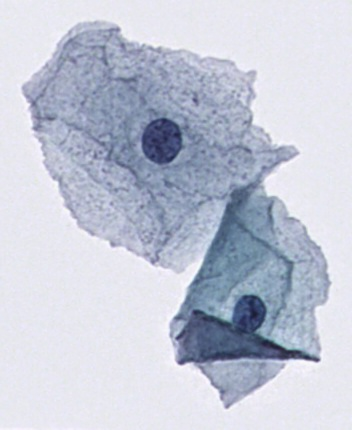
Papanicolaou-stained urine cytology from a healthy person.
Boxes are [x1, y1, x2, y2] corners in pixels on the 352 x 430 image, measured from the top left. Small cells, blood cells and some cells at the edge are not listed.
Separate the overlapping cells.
Cells identified: 2 superficial squamous cells.
- [20, 21, 298, 278]: superficial squamous cell
- [167, 170, 329, 411]: superficial squamous cell